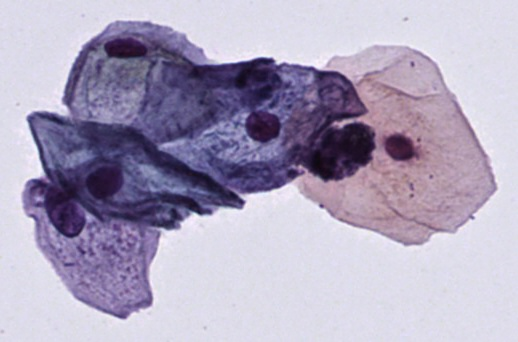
ThinPrep urine specimen, Pap stain; focal planes merged into one sharp picture.
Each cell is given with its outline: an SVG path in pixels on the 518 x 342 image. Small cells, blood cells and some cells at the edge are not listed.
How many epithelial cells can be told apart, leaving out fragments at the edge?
5 superficial squamous cells.
1. Superficial squamous cell: d="M63 104L75 123L91 135L101 150H126L151 156L158 144L174 143L199 136L227 118L267 105L277 91V65L273 59L267 57L229 65H211L198 46L171 27L147 21H115L88 42L74 61L65 85Z"
2. Superficial squamous cell: d="M368 111L346 74L278 64L269 59L206 67L181 62L152 63L141 112L123 133L119 146L125 153L135 154L140 162L158 167L168 178L201 192L215 195L263 192L302 176L315 152L331 136L337 120L359 117Z"
3. Superficial squamous cell: d="M336 56L308 85L285 123L281 143L282 158L299 192L305 199L319 204L338 220L368 232L396 238L409 246H425L440 234L466 228L496 193L498 171L479 141L473 124L452 95L442 71L424 54L397 45L371 46L354 55Z"
4. Superficial squamous cell: d="M27 118L31 135L39 148L41 165L51 185L63 197L80 204L87 215L97 222L177 231L191 215H212L223 207H244L245 201L241 194L223 186L210 175L185 167L171 155L158 150L137 129L79 121L51 111H34Z"
5. Superficial squamous cell: d="M27 182L22 204L27 215L34 220L37 249L70 294L86 306L117 319H126L129 315L150 307L153 298L149 269L161 230L151 192L145 178L133 162L107 157L74 167L57 168L43 179Z"